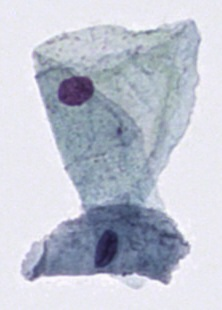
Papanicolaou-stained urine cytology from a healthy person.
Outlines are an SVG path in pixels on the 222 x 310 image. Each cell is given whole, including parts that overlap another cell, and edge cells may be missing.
1. Superficial squamous cell: d="M192 19L140 31L124 26L82 28L47 40L32 54L39 70L40 90L56 129L63 162L82 197L84 210L89 217L111 279L135 291H143L146 286L148 261L143 252L152 243L157 226L163 218L164 199L159 183L168 169L171 154L188 130L197 101L196 87L201 78L197 58L202 35Z"
2. Superficial squamous cell: d="M191 248L176 223L161 209L129 203H106L91 207L84 214L65 220L51 234L34 244L23 259L21 274L25 279L32 281L46 275L86 277L95 273H107L116 277L141 275L161 283H169L174 269Z"
In this view: 2 superficial squamous cells.